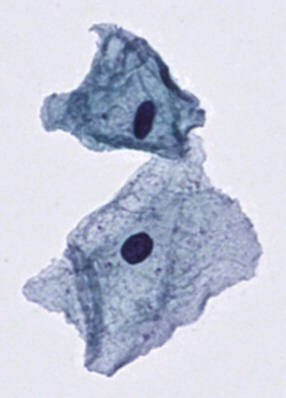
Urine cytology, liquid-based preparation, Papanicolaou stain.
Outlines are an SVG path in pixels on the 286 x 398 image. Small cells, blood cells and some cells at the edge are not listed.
1. Superficial squamous cell: d="M93 25L91 29L99 45L89 75L75 92L57 93L47 97L41 106L42 125L47 131H68L85 147L99 153L115 149H141L169 161L185 159L189 154L194 131L207 123V117L197 97L179 87L162 59L147 42L112 23Z"
2. Superficial squamous cell: d="M195 135L188 136L183 149L171 157L157 155L145 162L107 205L95 209L79 221L67 235L65 255L58 261L65 265L64 273L49 267L27 281L23 287V293L28 299L45 309L64 315L77 327L85 340L83 364L93 373L106 377L115 375L133 359L165 344L179 325L197 321L207 301L229 286L253 278L257 273L263 247L257 239L252 221L233 197L215 189L207 179L203 169L205 149Z"
Cells identified: 2 superficial squamous cells.